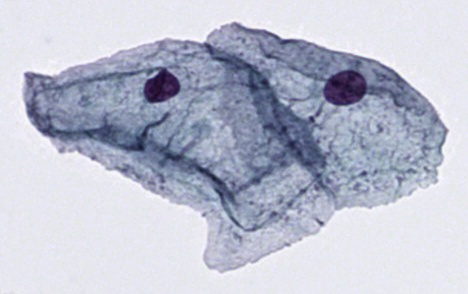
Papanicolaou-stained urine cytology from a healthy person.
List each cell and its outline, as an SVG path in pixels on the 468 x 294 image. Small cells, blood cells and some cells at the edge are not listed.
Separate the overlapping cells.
In this view: 2 superficial squamous cells.
Superficial squamous cell at d="M208 36V50L216 58L223 60L226 67L215 110L229 128L231 144L239 166L250 180L262 182L280 172L303 170L319 182L338 209L373 207L438 183L437 172L442 168L441 154L450 139V128H447L436 110L430 107L428 100L412 89L394 70L358 55L330 54L308 41L285 40L269 32L247 29L237 22L224 25Z"
Superficial squamous cell at d="M23 77L22 97L26 113L36 129L47 136L58 151L81 153L106 169L133 179L152 193L162 195L176 205L194 207L202 213L208 222V244L204 261L211 269L234 271L278 249L294 245L305 237L318 233L338 209L336 191L326 172V161L308 123L283 102L274 87L252 65L208 43L161 39L135 49L118 51L106 59L88 65L68 68L55 77L39 73H27Z"